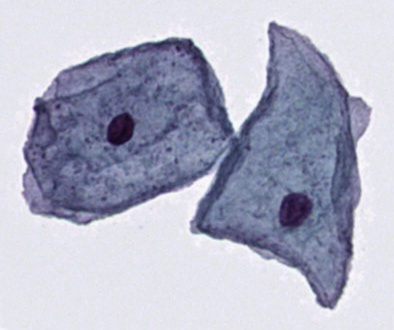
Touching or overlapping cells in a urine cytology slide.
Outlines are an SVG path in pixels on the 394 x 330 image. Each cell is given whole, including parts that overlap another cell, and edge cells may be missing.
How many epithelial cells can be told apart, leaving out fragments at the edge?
Cells identified: 2 superficial squamous cells.
1. Superficial squamous cell: d="M192 40L170 37L155 43H143L103 53L58 74L46 94L33 104V119L23 147L27 170L23 175V196L31 211L37 215L86 225L95 219L116 215L163 193L185 189L213 172L235 153L239 142L225 112L221 85L205 55Z"
2. Superficial squamous cell: d="M273 23L267 30L269 60L267 83L261 101L232 139L226 155L217 167L211 187L200 199L189 227L196 235L242 243L264 258L294 267L309 281L320 305L333 309L343 294L353 259L355 209L361 197L355 141L370 125L371 111L361 97L349 95L331 61L308 38L294 29Z"